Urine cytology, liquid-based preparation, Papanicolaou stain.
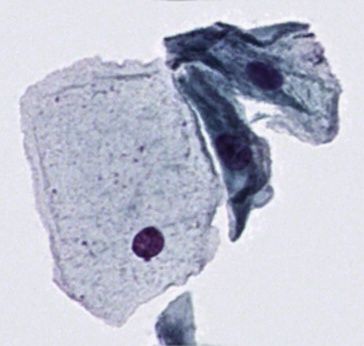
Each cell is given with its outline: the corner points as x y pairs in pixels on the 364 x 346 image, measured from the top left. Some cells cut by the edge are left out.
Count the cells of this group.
3 superficial squamous cells.
- [165 39 166 60 171 66 202 65 212 71 232 92 240 93 251 101 272 104 280 111 279 129 311 145 326 145 337 135 340 129 338 104 342 87 326 60 322 43 305 21 283 21 249 31 228 23 215 23 210 27 190 30]: superficial squamous epithelial cell
- [177 54 170 61 172 82 197 134 207 166 225 193 230 236 237 243 251 212 267 204 275 192 276 183 272 177 273 148 245 117 237 91 223 70 209 61]: superficial squamous epithelial cell
- [90 57 53 72 29 88 20 102 20 124 24 135 24 153 32 173 37 211 50 240 50 252 54 262 52 281 102 322 122 327 141 304 172 287 184 284 200 273 216 255 220 245 220 233 214 226 214 219 222 203 230 196 230 190 210 151 198 106 178 68 168 61 159 59 130 59 120 63]: superficial squamous epithelial cell